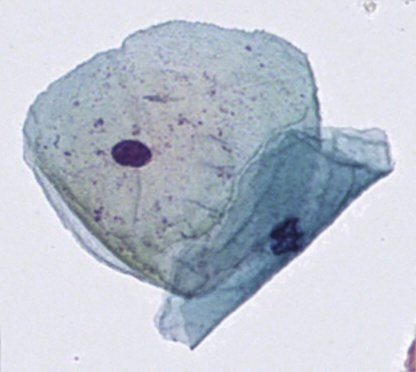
Urine cytology, liquid-based preparation, Papanicolaou stain.
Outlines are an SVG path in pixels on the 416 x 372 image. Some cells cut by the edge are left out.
- d="M172 20L130 34L117 50H106L97 54L82 66L74 68L64 78L50 84L33 102L26 115L24 160L61 221L92 256L110 268L131 274L142 282L159 286L183 298L194 299L228 284L246 256L262 244L274 222L293 207L312 181L322 154V116L312 67L305 54L290 43L264 30L244 32L226 30L214 24Z": superficial squamous epithelial cell
- d="M388 136L378 128L293 126L277 136L239 178L234 198L218 231L208 239L188 247L173 264L166 285L170 293L156 316L158 332L172 342L198 348L224 318L255 295L273 275L288 266L359 195L393 171L394 160Z": superficial squamous epithelial cell
Cells identified: 2 superficial squamous cells.